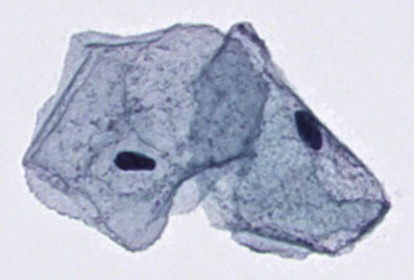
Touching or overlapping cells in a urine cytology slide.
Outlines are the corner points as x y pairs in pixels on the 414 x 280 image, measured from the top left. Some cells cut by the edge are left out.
Superficial squamous cell at [215 26 183 22 163 30 131 36 91 30 73 34 69 40 59 89 37 113 33 140 23 158 26 184 33 196 55 212 76 218 99 230 127 251 143 252 156 243 171 214 187 214 203 202 207 190 221 174 241 168 253 156 261 134 267 87 244 44]
Superficial squamous cell at [237 22 229 28 191 85 195 113 189 130 189 151 207 219 213 228 229 232 237 244 257 254 273 254 287 260 303 260 311 254 347 255 377 228 390 209 391 204 383 184 367 164 338 140 300 99 280 67 271 60 269 50 252 24]
Cells identified: 2 superficial squamous cells.